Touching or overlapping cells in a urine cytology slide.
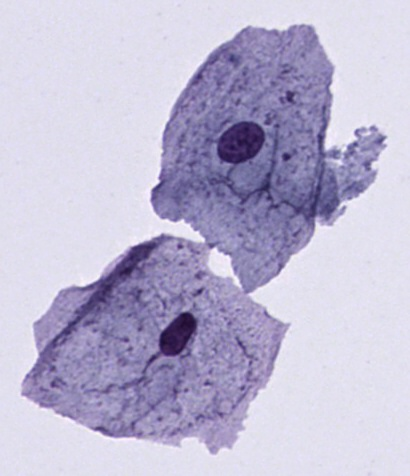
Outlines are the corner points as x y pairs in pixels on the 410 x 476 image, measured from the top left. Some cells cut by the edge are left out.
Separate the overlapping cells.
Cells identified: 2 superficial squamous cells.
Superficial squamous epithelial cell at [309 24 291 26 283 32 255 26 247 27 233 40 215 48 205 58 174 104 163 132 161 171 158 184 151 193 151 206 165 220 187 223 211 246 229 255 241 286 249 292 275 277 290 257 305 246 315 231 315 219 325 181 323 142 331 115 329 86 333 79 333 65 321 48 315 28]
Superficial squamous epithelial cell at [34 323 37 358 22 381 20 394 24 398 106 437 128 436 180 448 181 440 189 439 202 444 211 454 229 453 243 436 251 401 254 396 263 394 270 385 289 323 278 323 270 312 243 293 234 280 219 278 210 270 209 256 213 245 188 245 172 235 159 235 128 249 110 262 94 281 64 289 50 303 45 315]